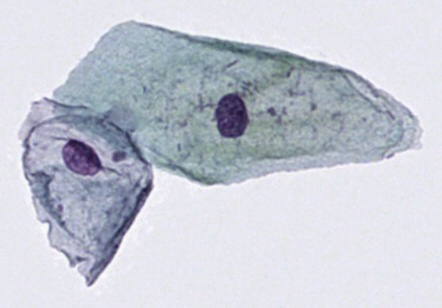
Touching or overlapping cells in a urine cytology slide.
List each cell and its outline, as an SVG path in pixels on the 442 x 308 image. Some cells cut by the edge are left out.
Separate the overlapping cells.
In this view: 2 superficial squamous cells.
1. Superficial squamous cell: d="M55 92V103L59 111L75 127L110 146L127 150L147 160L156 168L205 186L245 182L275 172H296L354 162H376L403 150H415L421 144V126L415 114L387 92L375 88L365 78L346 68L307 60L276 48L183 34L139 22H125L111 28Z"
2. Superficial squamous cell: d="M43 98L33 102L19 128V139L23 144V172L31 187L37 217L49 225L50 244L63 253L91 285L112 260L125 232L151 194L152 164L140 152L126 123L118 114H97L86 107L65 106Z"